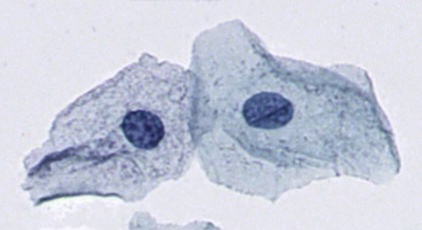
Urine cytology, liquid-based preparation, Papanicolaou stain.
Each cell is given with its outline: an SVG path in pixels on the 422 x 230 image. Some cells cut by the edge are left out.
- d="M196 37L191 52V66L187 71V122L189 135L202 169L213 182L246 195L277 199L293 189L338 175L359 177L380 185L387 183L401 171V160L391 125L375 98L373 83L363 69L353 65L318 67L297 59L277 57L236 19L215 26Z": superficial squamous epithelial cell
- d="M204 83L188 69L174 63H162L148 53L141 56L137 63L127 66L83 94L55 117L51 133L44 145L30 151L24 159L23 187L36 205H42L51 199L81 195L117 197L135 203L159 183L179 178L192 165L201 143L214 130L217 121L214 105Z": superficial squamous epithelial cell
Cells identified: 2 superficial squamous cells.